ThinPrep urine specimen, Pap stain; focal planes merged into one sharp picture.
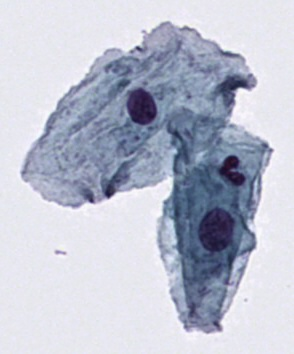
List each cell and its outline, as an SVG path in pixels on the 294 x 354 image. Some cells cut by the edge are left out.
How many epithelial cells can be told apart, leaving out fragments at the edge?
Cells identified: 2 superficial squamous cells.
1. Superficial squamous cell: d="M244 58L222 50L215 42L202 38L192 27H175L168 22L149 31L138 46L127 53L117 49L108 50L98 58L85 79L61 99L45 123L42 135L23 161L21 176L41 196L66 207L98 203L120 191L141 189L164 181L183 162L213 143L215 135L229 122L235 108L236 92L256 85L257 81Z"
2. Superficial squamous cell: d="M177 115L172 119L171 129L180 135L183 147L175 163V185L158 221L157 239L161 258L170 277L171 299L179 311L183 327L189 331L219 333L224 315L245 274L249 256L257 245V236L251 222L259 208L261 179L273 151L267 142L247 133L239 125H212L189 115Z"